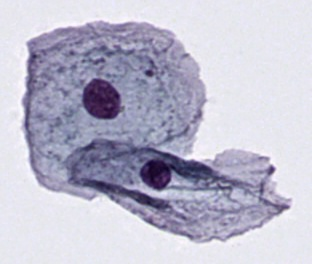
Touching or overlapping cells in a urine cytology slide.
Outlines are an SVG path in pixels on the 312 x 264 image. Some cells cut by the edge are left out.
Superficial squamous epithelial cell at d="M164 28L150 26L145 22L110 24L94 20L81 26L57 28L30 40L26 46L28 61L26 90L22 98V131L30 152V168L44 188L90 200L100 194L101 187L116 166L130 164L157 152L184 157L192 152L197 130L202 123L206 90L196 60L187 53L178 38Z"
Superficial squamous epithelial cell at d="M74 158V190L78 196L92 198L104 195L150 226L194 242L232 239L260 228L278 215L288 212L292 206V200L276 186V166L271 159L234 148L223 151L208 164L182 159L153 148H134L118 140L102 138L84 147Z"
Cells identified: 2 superficial squamous cells.